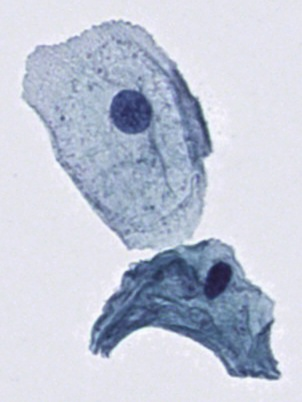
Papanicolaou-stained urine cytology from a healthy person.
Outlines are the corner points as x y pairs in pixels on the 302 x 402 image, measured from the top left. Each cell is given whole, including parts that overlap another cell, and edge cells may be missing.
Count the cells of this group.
2 superficial squamous cells.
- [32 50 27 58 23 77 23 99 45 124 56 160 67 171 94 212 121 237 129 249 160 251 188 241 203 215 207 189 207 173 203 161 213 146 203 110 171 57 144 28 127 21 106 21 79 33 65 43 41 45]: superficial squamous epithelial cell
- [281 375 271 349 275 303 246 277 233 249 219 239 203 239 191 245 168 249 147 261 133 264 125 271 118 290 107 300 94 323 89 339 91 353 106 357 116 344 135 329 163 327 211 349 221 359 227 373 235 378 255 377 277 381]: superficial squamous epithelial cell